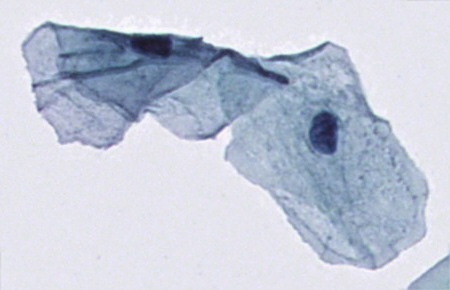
ThinPrep urine specimen, Pap stain; focal planes merged into one sharp picture.
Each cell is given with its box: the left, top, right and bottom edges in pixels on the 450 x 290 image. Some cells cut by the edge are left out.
- left=21, top=23, right=269, bottom=149: superficial squamous epithelial cell
- left=219, top=43, right=429, bottom=269: superficial squamous epithelial cell
Cells identified: 2 superficial squamous cells.